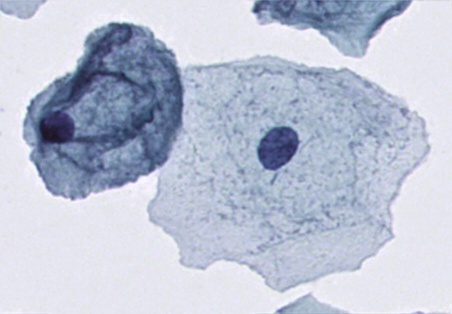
ThinPrep urine specimen, Pap stain; focal planes merged into one sharp picture.
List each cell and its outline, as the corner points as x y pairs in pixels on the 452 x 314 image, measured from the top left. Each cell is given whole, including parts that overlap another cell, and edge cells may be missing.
1. Superficial squamous cell: [148 27 133 23 110 23 94 30 84 41 84 53 74 71 51 82 28 105 22 136 30 147 33 164 53 195 66 199 84 199 93 193 126 185 156 170 169 156 182 126 184 85 173 53]
2. Superficial squamous cell: [184 68 180 75 182 92 178 121 164 132 160 142 162 166 158 171 158 191 148 206 151 222 177 243 180 261 190 269 206 269 220 259 227 259 254 270 269 287 287 291 328 273 354 271 387 244 394 234 392 203 401 191 407 175 425 160 430 152 426 124 401 98 347 69 307 67 278 57 252 57 211 65 196 63]
Cells identified: 2 superficial squamous cells.